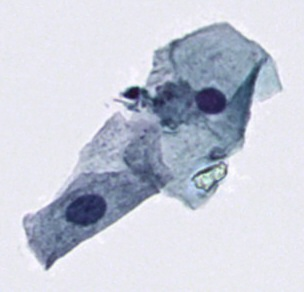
ThinPrep urine specimen, Pap stain; focal planes merged into one sharp picture.
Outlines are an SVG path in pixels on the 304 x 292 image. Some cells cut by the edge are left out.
Superficial squamous epithelial cell at d="M227 21L186 34L156 51L144 91L137 101L132 138L125 147L126 161L132 169L168 194L176 196L192 210L202 206L215 193L226 168L225 160L241 149L255 100L262 103L283 92L276 63L252 36L235 29Z"
Superficial squamous epithelial cell at d="M157 121L152 118H126L122 112L109 117L98 134L82 148L76 173L66 188L47 207L24 216L22 226L28 246L43 267L50 268L80 242L100 233L163 188L168 179V168L160 157V128Z"
In this view: 2 superficial squamous cells.